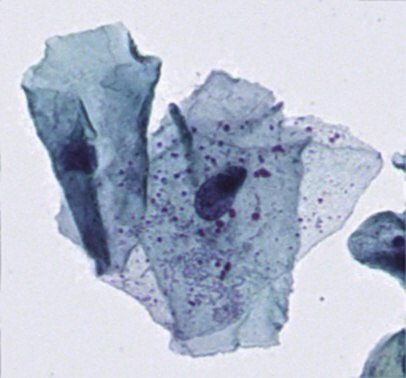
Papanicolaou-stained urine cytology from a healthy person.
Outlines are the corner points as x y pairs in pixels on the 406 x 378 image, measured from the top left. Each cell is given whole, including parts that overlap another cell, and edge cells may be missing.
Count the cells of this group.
In this view: 3 superficial squamous cells.
1. Superficial squamous epithelial cell: [120 24 102 25 67 37 50 38 44 45 42 60 28 67 21 78 37 135 53 175 69 203 96 276 115 274 121 270 143 238 142 219 147 204 149 180 147 118 162 66 160 58 148 58 138 53 131 34]
2. Superficial squamous epithelial cell: [223 71 214 72 198 89 175 103 150 136 113 157 106 165 107 181 116 198 116 222 119 225 131 226 143 238 159 280 175 310 178 331 169 347 169 353 181 358 214 358 228 354 238 347 245 351 272 350 281 346 281 329 290 320 288 298 293 292 292 273 301 244 301 155 314 135 311 131 287 124 281 101 275 102 274 93 261 82 251 78 232 77]
3. Superficial squamous epithelial cell: [380 154 356 141 341 126 309 117 285 119 282 103 246 120 196 119 168 123 108 163 102 174 63 193 57 216 58 230 65 238 86 250 98 280 111 284 117 291 128 294 145 305 152 319 161 328 180 339 191 340 233 326 248 314 265 289 341 228 363 191 379 175 382 166]